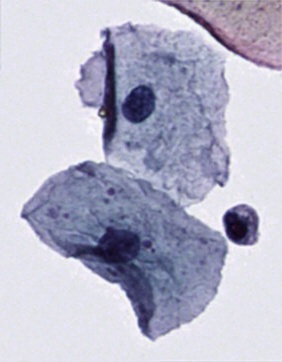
Touching or overlapping cells in a urine cytology slide.
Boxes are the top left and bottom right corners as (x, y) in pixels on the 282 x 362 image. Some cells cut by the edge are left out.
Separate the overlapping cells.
Cells identified: 2 superficial squamous cells.
Superficial squamous cell at (97, 23), (231, 207)
Superficial squamous cell at (21, 161), (229, 339)